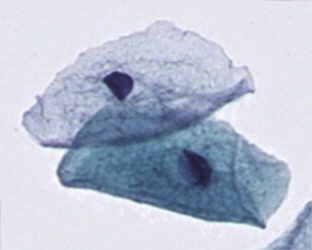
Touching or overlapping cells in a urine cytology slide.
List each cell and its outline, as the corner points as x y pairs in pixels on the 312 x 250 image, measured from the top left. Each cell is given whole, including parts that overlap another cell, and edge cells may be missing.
1. Superficial squamous epithelial cell: [254 81 251 72 234 65 218 44 204 39 194 31 182 31 169 21 157 21 140 33 115 39 80 53 75 62 50 83 33 107 22 115 24 129 42 146 54 149 97 149 116 143 152 139 160 134 191 127 214 115 220 107 252 93]
2. Superficial squamous epithelial cell: [56 173 59 181 66 187 96 189 212 223 244 223 254 227 266 227 270 215 286 197 292 177 286 163 248 142 226 122 216 117 168 115 151 119 122 109 111 109 98 115 63 157]
In this view: 2 superficial squamous cells.